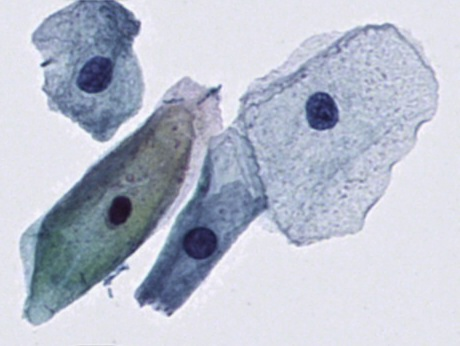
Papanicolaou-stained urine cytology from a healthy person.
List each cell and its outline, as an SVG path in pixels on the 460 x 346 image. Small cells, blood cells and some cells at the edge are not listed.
1. Superficial squamous cell: d="M76 1L42 21L32 35V42L44 59L42 86L48 97L49 107L69 117L96 141L106 143L113 138L124 121L133 118L142 109L146 87L132 47L139 33L140 23L121 3Z"
2. Superficial squamous cell: d="M392 23L363 25L346 33H321L312 36L279 68L251 82L242 95L236 119L228 130L240 175L247 186L263 199L270 224L298 247L358 233L364 226L367 214L386 191L392 167L411 151L420 125L436 114V74L418 41Z"
3. Superficial squamous cell: d="M218 88L201 85L190 77H184L173 84L152 115L139 128L94 163L86 175L44 217L25 230L20 238V259L28 290L24 305L25 320L32 325L46 322L60 309L74 303L86 291L114 274L170 215L184 193L190 189L194 177L200 176L201 185L204 183L208 157L224 133Z"
4. Superficial squamous cell: d="M232 130H226L211 148L204 164L200 187L173 221L154 267L136 290L134 297L138 304L151 305L164 315L174 314L206 279L246 227L265 211L268 199L260 187L257 171L242 173L233 167L232 157L239 145L251 151L245 140Z"
Cells identified: 4 superficial squamous cells.